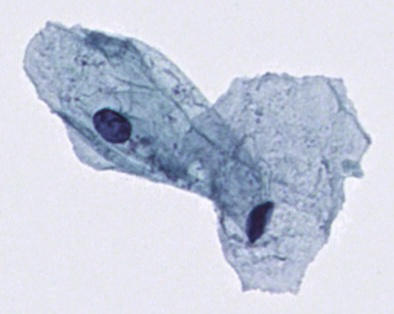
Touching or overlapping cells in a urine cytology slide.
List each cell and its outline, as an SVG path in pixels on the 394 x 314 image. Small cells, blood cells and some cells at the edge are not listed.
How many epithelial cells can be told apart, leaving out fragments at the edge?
2 superficial squamous cells.
1. Superficial squamous epithelial cell: d="M33 37L23 57L24 70L39 97L67 125L72 147L83 163L100 171H118L154 183H169L185 191L199 193L214 202L217 210L239 219L247 218L263 201L265 178L254 155L237 131L210 107L202 92L185 73L163 54L139 39L106 35L85 27H64L57 21L47 23Z"
2. Superficial squamous epithelial cell: d="M241 77L233 81L213 107L195 119L181 145L187 187L190 191L208 197L214 203L223 255L239 273L243 289L297 293L304 271L318 250L327 243L333 220L341 211L345 201L343 181L347 177L361 175L359 161L370 146L371 138L359 122L355 106L347 97L344 82L337 77H291L286 73H265L251 79Z"